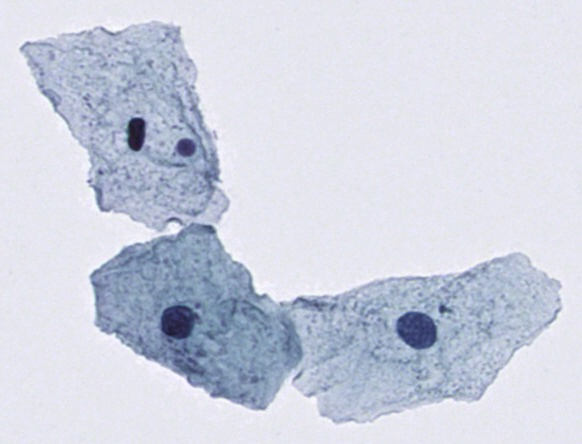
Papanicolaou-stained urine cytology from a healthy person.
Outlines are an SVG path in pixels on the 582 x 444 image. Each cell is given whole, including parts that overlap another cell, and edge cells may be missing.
1. Superficial squamous cell: d="M21 47L23 58L26 59L38 88L55 112L64 119L79 144L91 155L89 185L95 192L97 206L105 212H121L158 232L195 226L211 228L220 221L229 207V200L219 187L221 167L217 136L204 122L195 90L197 70L187 56L177 26L166 22H149L129 26L117 32L93 28L38 42H27Z"
2. Superficial squamous cell: d="M94 271L91 286L95 292V323L98 328L114 335L141 356L183 375L190 385L203 389L214 398H225L253 410H265L301 361L303 350L300 338L285 310L271 297L254 290L249 270L228 255L216 230L211 226L195 224L185 227L173 236L163 235L148 242L133 244L123 248L117 256Z"
3. Superficial squamous cell: d="M561 284L533 267L524 254L516 252L481 263L459 274L383 278L335 296H299L285 302L279 308L283 352L292 371V386L301 394L317 399L319 413L337 424H366L385 414L432 404L445 398L461 402L477 401L482 398L511 356L533 342L554 322L562 307Z"
Cells identified: 3 superficial squamous cells.